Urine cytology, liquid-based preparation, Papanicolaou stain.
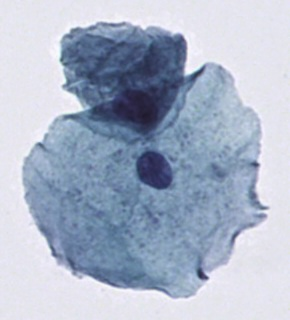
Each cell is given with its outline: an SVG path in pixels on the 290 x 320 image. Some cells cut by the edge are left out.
- d="M67 32L61 40V63L65 72L63 87L67 93L80 100L90 124L96 130L116 138H144L155 134L175 113L183 98L187 82V44L181 35L157 26L137 28L128 22H97L92 26Z": superficial squamous epithelial cell
- d="M223 67L209 62L172 89L160 91L151 88H131L113 100L81 112L61 114L53 120L45 138L33 146L24 160L23 187L25 200L36 226L47 238L57 262L77 276H90L116 288L161 290L172 298H189L205 284L211 273L229 261L237 234L267 220V210L257 195L261 151L259 117L243 104L237 94L235 80Z": superficial squamous epithelial cell
2 superficial squamous cells.